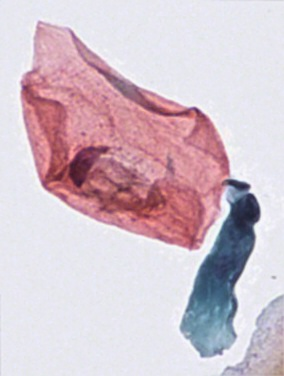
Papanicolaou-stained urine cytology from a healthy person.
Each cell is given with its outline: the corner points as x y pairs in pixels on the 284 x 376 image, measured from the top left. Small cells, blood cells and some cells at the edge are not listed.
- [38 23 34 30 32 68 20 80 20 102 24 128 42 186 66 206 89 218 160 242 182 246 188 250 200 250 207 233 222 212 222 195 225 193 235 199 248 190 244 182 231 179 230 161 222 138 212 121 198 108 162 98 128 82 89 50 70 29 46 21]: superficial squamous cell
- [251 194 234 202 214 248 202 262 196 275 190 300 182 316 180 331 202 358 220 355 232 347 236 340 236 286 254 250 254 228 260 220 258 201]: superficial squamous cell
In this view: 2 superficial squamous cells.